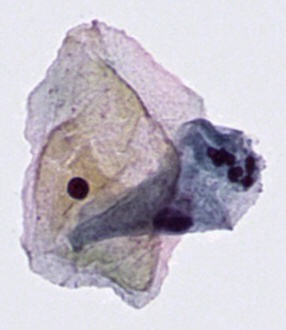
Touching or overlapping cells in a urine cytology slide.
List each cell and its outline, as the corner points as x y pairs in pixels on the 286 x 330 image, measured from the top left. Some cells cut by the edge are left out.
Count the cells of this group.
2 superficial squamous cells.
1. Superficial squamous epithelial cell: [99 21 73 27 65 35 45 78 27 97 25 137 33 151 33 159 25 169 21 191 25 217 21 244 29 255 53 251 73 263 83 247 97 241 133 237 153 231 159 213 174 196 181 175 179 147 191 125 205 119 204 103 198 94 162 68 135 39 120 29]
2. Superficial squamous epithelial cell: [263 183 237 159 222 172 209 168 199 154 201 144 198 138 201 127 207 121 194 121 177 133 170 150 161 157 157 169 145 181 111 203 98 203 89 207 71 227 61 244 40 243 28 247 26 251 29 267 34 273 55 285 109 287 129 307 143 309 159 294 169 271 169 259 179 239 187 233 233 228 259 199]